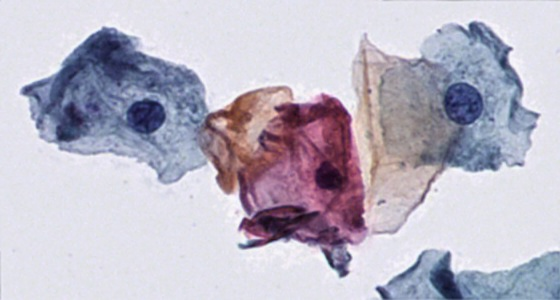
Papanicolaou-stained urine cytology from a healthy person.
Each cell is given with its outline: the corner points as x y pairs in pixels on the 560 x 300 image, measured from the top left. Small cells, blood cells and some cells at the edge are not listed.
Superficial squamous cell at [483 22 472 22 467 26 445 24 423 42 418 57 394 58 381 72 376 86 376 106 382 141 390 153 404 162 436 170 461 168 470 172 516 168 524 163 530 148 532 130 540 117 536 111 524 108 520 104 524 87 518 72 510 66 512 51]
Superficial squamous cell at [21 90 22 96 30 103 30 114 39 134 44 140 70 154 116 154 136 158 157 171 164 184 172 184 188 170 207 163 229 169 228 146 224 135 209 117 206 109 206 92 199 77 180 64 144 54 140 50 138 39 112 28 98 30 66 58 57 74 33 82]
Superficial squamous cell at [363 32 352 74 356 104 344 132 344 171 353 208 362 225 372 235 396 235 460 149 467 134 467 97 462 84 448 68 424 55 390 52 377 46 368 32]
Superficial squamous cell at [292 85 246 91 228 102 195 131 211 164 214 179 223 192 237 193 290 152 300 119 298 100]
Superficial squamous cell at [331 91 321 89 295 101 277 105 267 113 257 141 237 178 242 241 247 252 276 252 305 244 313 247 324 258 362 244 366 238 369 218 359 131 351 111]
5 superficial squamous cells.